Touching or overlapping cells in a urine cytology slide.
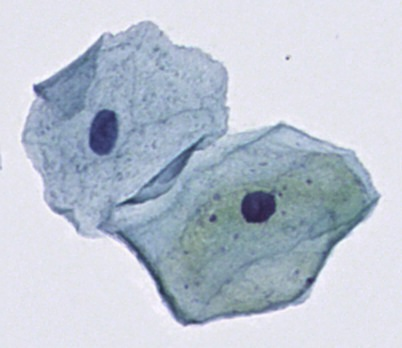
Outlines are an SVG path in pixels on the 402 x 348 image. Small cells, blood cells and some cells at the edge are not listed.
- d="M148 20L139 22L122 33L104 34L84 55L39 83L35 88L37 98L29 110L21 142L28 158L43 179V196L47 206L69 220L85 238H97L106 233L119 209L132 204H145L165 194L183 171L189 154L227 132L229 112L227 70L224 65L199 48L173 44L157 25Z": superficial squamous epithelial cell
- d="M351 150L313 138L285 123L209 138L175 158L129 199L111 206L101 220V231L132 251L152 276L161 300L171 316L185 326L275 312L287 306L299 305L309 298L317 275L331 251L360 222L369 218L379 202V192L375 189L369 172Z": superficial squamous epithelial cell
Cells identified: 2 superficial squamous cells.